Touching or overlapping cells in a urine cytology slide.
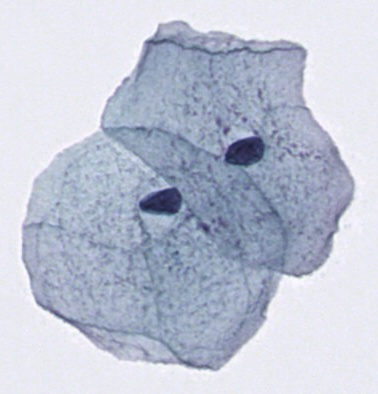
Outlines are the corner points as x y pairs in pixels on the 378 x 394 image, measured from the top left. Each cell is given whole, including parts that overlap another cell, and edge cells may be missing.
Superficial squamous epithelial cell at [161 24 141 47 139 61 129 77 110 96 101 117 104 134 140 158 175 189 192 217 224 255 248 267 267 269 290 277 305 277 324 264 331 253 339 219 353 200 355 181 332 139 319 127 303 99 303 71 307 51 293 41 248 41 217 31 200 34 182 21]
Superficial squamous epithelial cell at [60 152 35 179 23 221 23 263 29 271 35 301 52 315 77 328 100 349 124 361 145 361 164 365 178 363 206 371 221 369 265 323 270 301 279 288 285 266 287 235 281 220 263 193 238 167 207 155 188 140 163 129 138 125 104 129]
2 superficial squamous cells.